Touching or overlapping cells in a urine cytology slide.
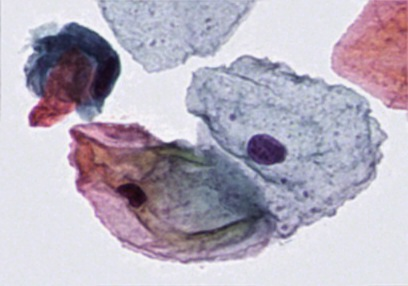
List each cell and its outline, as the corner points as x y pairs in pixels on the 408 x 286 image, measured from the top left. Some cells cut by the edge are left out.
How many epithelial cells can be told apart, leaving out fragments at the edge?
Cells identified: 2 superficial squamous cells.
- [242 57 231 67 224 65 197 70 191 79 193 86 186 97 188 113 198 118 197 144 202 153 202 165 212 180 220 203 255 229 260 243 269 245 287 239 297 229 309 226 321 217 329 219 342 204 360 196 376 180 377 165 382 162 379 145 388 141 389 137 377 125 376 119 370 117 369 102 356 91 341 85 329 88 324 80 303 78 280 63 270 64 267 58 261 60]: superficial squamous epithelial cell
- [71 126 68 162 76 169 76 191 91 204 101 224 128 250 152 259 187 265 237 261 260 255 276 235 276 226 254 177 237 160 207 139 201 139 193 145 184 139 162 143 144 125 138 123 82 123]: superficial squamous epithelial cell